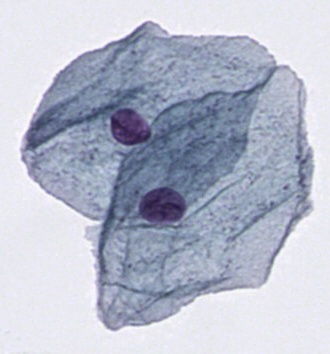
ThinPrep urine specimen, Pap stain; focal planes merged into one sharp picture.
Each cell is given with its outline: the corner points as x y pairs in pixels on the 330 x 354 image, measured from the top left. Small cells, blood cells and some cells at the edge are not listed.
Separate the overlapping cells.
Cells identified: 2 superficial squamous cells.
Superficial squamous epithelial cell at [262 44 244 35 172 37 159 24 145 23 119 41 95 51 88 51 57 73 32 117 21 147 22 159 31 179 49 195 61 199 93 221 106 221 111 217 131 214 153 193 167 192 185 201 200 203 219 189 241 161 247 147 247 135 259 93 267 87 277 71 273 56]
Superficial squamous epithelial cell at [291 68 279 65 267 81 252 91 209 95 180 101 167 107 154 121 149 139 124 162 113 187 106 218 101 224 91 226 87 231 95 259 96 313 107 329 118 331 129 325 155 323 175 314 204 293 256 289 267 281 271 275 273 261 294 228 313 211 311 187 315 156 305 123 307 92 303 81]